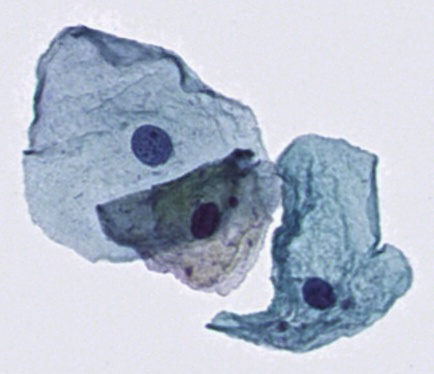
Papanicolaou-stained urine cytology from a healthy person.
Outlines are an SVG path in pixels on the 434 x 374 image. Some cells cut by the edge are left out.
Superficial squamous cell at d="M61 30L41 55L37 65V88L33 102L35 117L27 133L29 147L23 155V187L29 215L49 239L75 249L84 258L115 263H128L141 257L153 261L158 257L172 255L189 243L221 230L228 220L247 205L258 172L269 162L265 157L257 118L251 109L241 101L221 95L206 86L175 52L102 33L85 25H72Z"
Superficial squamous cell at d="M283 183L276 165L271 161L256 159L249 153H233L225 159L207 163L179 179L109 201L100 208L99 221L104 232L133 247L151 270L173 273L191 289L211 291L225 297L245 281L257 263L271 216L283 199Z"
Superficial squamous cell at d="M303 135L293 139L283 149L273 167L279 181V203L283 219L271 237L273 297L269 307L261 313L249 315L219 313L207 325L209 329L268 349L308 353L341 337L355 335L377 322L412 285L413 272L405 255L391 245H384L381 241L379 195L375 180L376 156L353 147L342 139Z"
3 superficial squamous cells.